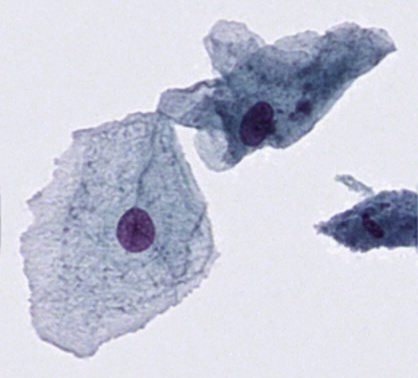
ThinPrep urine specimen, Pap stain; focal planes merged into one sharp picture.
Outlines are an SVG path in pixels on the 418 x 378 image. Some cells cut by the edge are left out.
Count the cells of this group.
Cells identified: 2 superficial squamous cells.
- d="M157 113L175 125L194 129L197 133V155L209 168L227 171L255 150L263 147L283 149L301 138L330 110L351 83L373 69L395 45L382 29H365L353 23H341L327 33L303 31L267 45L240 23L220 21L205 39V49L213 61L217 77L201 81L193 87L166 90L158 101Z": superficial squamous epithelial cell
- d="M157 111L130 113L119 121H109L93 129L75 132L71 137L70 147L55 162L51 183L29 197L27 205L35 219L21 237L19 247L31 293V321L40 338L74 357H93L107 340L138 331L153 317L183 301L203 283L218 259L219 253L214 244L204 195L195 181L192 167L183 153L173 123Z": superficial squamous epithelial cell